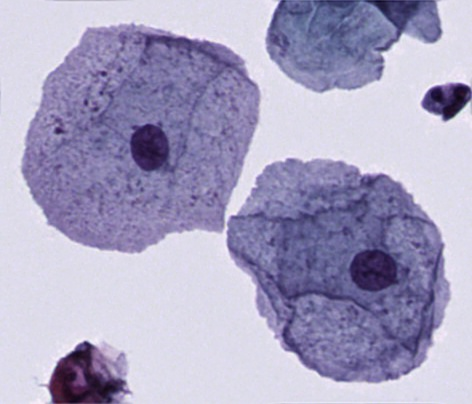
Papanicolaou-stained urine cytology from a healthy person.
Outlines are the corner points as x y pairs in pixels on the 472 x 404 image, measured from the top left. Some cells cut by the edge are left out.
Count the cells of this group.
Cells identified: 2 superficial squamous cells.
1. Superficial squamous cell: [87 29 75 49 44 80 41 104 26 136 22 174 32 198 45 212 47 221 70 240 84 246 131 254 147 249 172 232 222 231 226 204 242 172 244 158 260 115 260 88 249 78 243 60 232 50 216 42 187 38 147 26 118 24 108 28]
2. Superficial squamous cell: [270 165 257 178 251 195 242 208 229 220 226 244 237 266 255 284 254 301 257 310 268 322 280 346 296 354 306 368 338 382 391 382 422 365 430 352 436 329 444 320 446 306 452 294 444 271 444 244 438 226 402 185 385 174 362 174 346 162 315 158 307 162 298 158 287 158]